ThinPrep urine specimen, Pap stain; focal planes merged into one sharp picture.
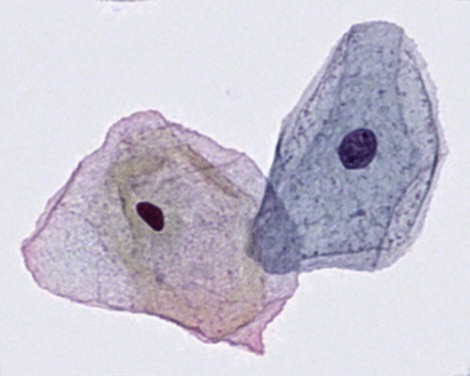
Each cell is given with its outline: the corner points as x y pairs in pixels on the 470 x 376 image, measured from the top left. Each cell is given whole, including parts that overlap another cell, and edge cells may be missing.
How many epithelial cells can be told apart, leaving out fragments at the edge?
Cells identified: 2 superficial squamous cells.
Superficial squamous cell at [395 23 375 20 355 24 349 28 332 48 329 58 307 86 299 104 283 118 265 200 247 241 249 256 264 269 275 274 311 272 325 268 379 272 407 253 419 238 439 168 448 156 449 148 437 116 437 89 427 70 427 63 417 44]
Superficial squamous cell at [121 118 111 126 102 146 93 154 85 156 67 184 52 195 39 216 33 234 23 240 21 254 34 281 41 289 79 304 116 312 151 314 176 324 202 342 224 342 234 348 263 354 263 332 295 294 297 273 303 254 303 242 281 198 265 180 259 166 245 153 226 148 191 128 175 124 155 110 143 110]